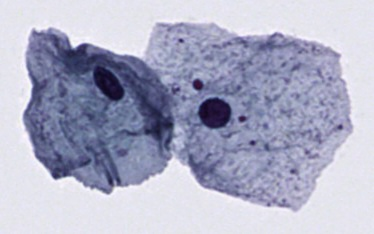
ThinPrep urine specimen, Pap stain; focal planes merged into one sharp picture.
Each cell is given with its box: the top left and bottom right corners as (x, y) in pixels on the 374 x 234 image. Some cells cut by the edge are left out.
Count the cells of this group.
Cells identified: 2 superficial squamous cells.
1. Superficial squamous cell: (23, 29), (173, 193)
2. Superficial squamous cell: (133, 23), (353, 211)